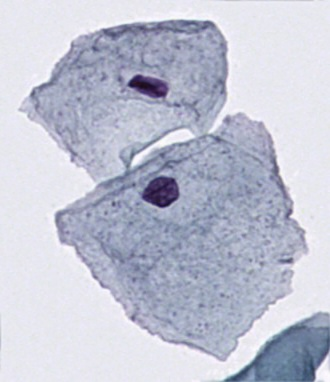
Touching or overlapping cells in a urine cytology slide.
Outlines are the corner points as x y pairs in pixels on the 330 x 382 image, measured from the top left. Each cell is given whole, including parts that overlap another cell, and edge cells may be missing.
Superficial squamous cell at [215 23 128 23 80 35 72 41 62 60 55 65 50 79 32 90 19 109 29 119 43 125 72 161 84 168 97 182 108 183 122 179 134 156 167 133 185 129 202 137 214 125 227 98 229 71 227 41]
Superficial squamous cell at [245 113 234 113 226 117 215 133 150 150 137 166 107 181 101 181 95 189 73 204 63 207 55 215 59 241 75 249 97 283 117 299 117 303 135 325 167 343 187 345 220 361 228 360 237 347 239 337 252 328 272 303 290 294 293 287 293 265 308 252 304 230 292 217 293 200 279 175 273 140 266 126]
Cells identified: 2 superficial squamous cells.